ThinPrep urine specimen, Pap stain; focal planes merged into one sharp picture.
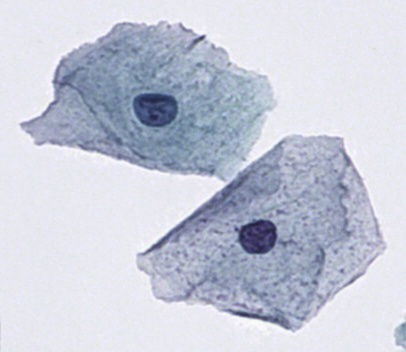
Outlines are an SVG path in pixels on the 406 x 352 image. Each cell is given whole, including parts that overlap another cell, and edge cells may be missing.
Superficial squamous epithelial cell at d="M21 126L42 146L81 148L87 152L125 160L147 170L169 174L214 176L229 182L236 178L255 148L263 130L265 116L275 108V96L263 74L249 72L233 65L223 48L215 46L205 36L175 22H158L153 26L121 22L103 38L75 49L62 59L53 74L52 102L41 116Z"
Superficial squamous epithelial cell at d="M342 139L335 136H286L269 152L249 164L232 183L212 195L192 215L168 231L160 241L140 253L135 259L136 266L150 276L153 295L163 302L215 306L223 312L265 320L293 332L305 326L325 302L361 276L387 244L377 224L365 184L353 166Z"
Cells identified: 2 superficial squamous cells.